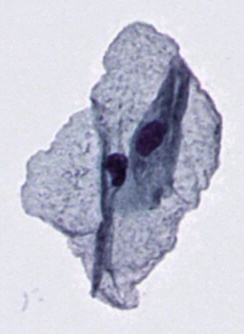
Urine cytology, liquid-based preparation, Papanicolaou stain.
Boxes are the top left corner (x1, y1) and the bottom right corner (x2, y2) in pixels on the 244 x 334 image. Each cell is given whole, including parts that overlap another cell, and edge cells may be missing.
- x1=105, y1=57, x2=191, y2=214: superficial squamous epithelial cell
- x1=21, y1=23, x2=223, y2=310: superficial squamous epithelial cell
Cells identified: 2 superficial squamous cells.